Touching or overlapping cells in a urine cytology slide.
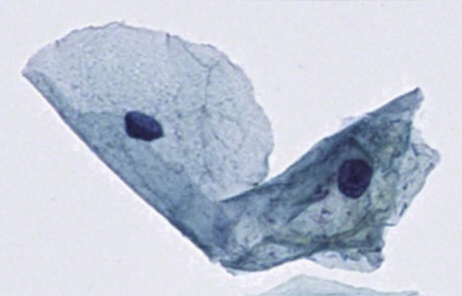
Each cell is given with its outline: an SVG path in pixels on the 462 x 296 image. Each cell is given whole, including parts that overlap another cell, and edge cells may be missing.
- d="M32 55L21 70L24 78L43 94L68 127L131 190L161 212L210 259L219 260L242 210L243 198L261 186L269 176L273 132L271 124L256 102L247 74L217 48L188 42L169 32L136 28L119 22L79 28Z": superficial squamous epithelial cell
- d="M423 92L412 90L360 118L343 132L317 142L302 159L277 178L244 194L214 203L211 210V241L207 248L210 258L234 274L261 272L301 258H311L319 265L333 270L370 272L379 268L383 261L386 227L401 220L411 200L423 188L429 172L441 160L436 150L413 128V117L422 104Z": superficial squamous epithelial cell
2 superficial squamous cells.